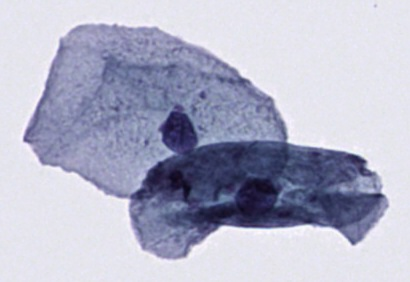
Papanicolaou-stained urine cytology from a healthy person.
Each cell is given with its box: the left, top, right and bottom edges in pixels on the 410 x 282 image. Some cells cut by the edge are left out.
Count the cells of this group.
2 superficial squamous cells.
Superficial squamous cell at left=23, top=25, right=287, bottom=199
Superficial squamous cell at left=129, top=141, right=389, bottom=260